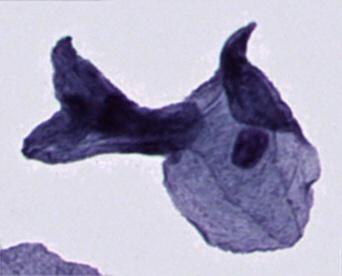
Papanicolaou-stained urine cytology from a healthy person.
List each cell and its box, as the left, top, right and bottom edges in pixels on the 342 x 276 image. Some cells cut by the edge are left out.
1. Superficial squamous cell: left=220, top=21, right=304, bottom=137
2. Superficial squamous cell: left=21, top=36, right=203, bottom=164
3. Superficial squamous cell: left=163, top=60, right=321, bottom=254
3 superficial squamous cells.